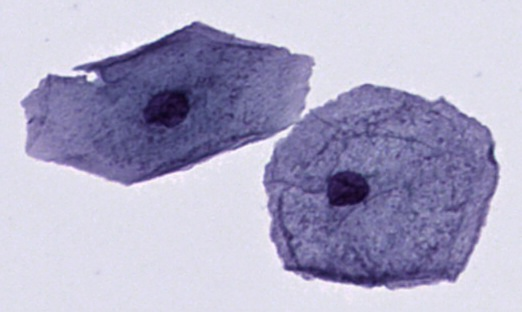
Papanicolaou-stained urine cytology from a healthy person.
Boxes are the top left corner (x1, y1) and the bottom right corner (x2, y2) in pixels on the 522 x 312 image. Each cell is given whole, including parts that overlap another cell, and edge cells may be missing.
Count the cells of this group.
Cells identified: 2 superficial squamous cells.
1. Superficial squamous cell: x1=21, y1=22, x2=315, y2=184
2. Superficial squamous cell: x1=263, y1=84, x2=499, y2=290